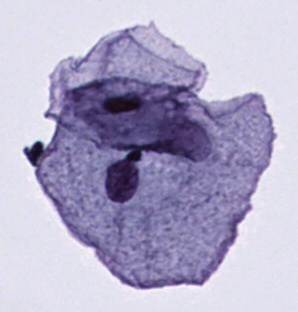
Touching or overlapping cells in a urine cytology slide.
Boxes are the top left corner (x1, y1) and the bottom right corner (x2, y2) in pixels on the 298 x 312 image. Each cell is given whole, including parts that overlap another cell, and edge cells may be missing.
- x1=45, y1=24, x2=207, y2=158: superficial squamous cell
- x1=35, y1=78, x2=275, y2=290: superficial squamous cell
Cells identified: 2 superficial squamous cells.